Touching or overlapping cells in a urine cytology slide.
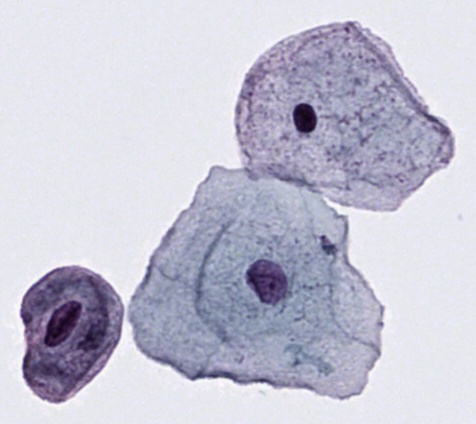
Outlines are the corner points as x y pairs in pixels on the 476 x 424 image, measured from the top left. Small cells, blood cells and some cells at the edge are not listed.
1. Superficial squamous epithelial cell: [264 52 247 71 234 106 234 133 244 168 251 174 310 188 340 206 392 212 429 176 450 164 456 150 453 134 444 121 428 112 428 106 412 82 404 76 385 41 358 22 334 22 292 34]
2. Superficial squamous epithelial cell: [212 166 197 188 189 207 179 215 164 234 158 248 152 252 143 280 130 300 126 317 132 329 134 344 146 357 174 368 190 380 230 378 238 384 262 382 276 388 310 390 338 400 358 396 368 382 370 368 380 358 384 310 365 277 348 259 348 221 292 168 272 164 249 164 240 168]
3. Superficial squamous epithelial cell: [82 266 60 266 29 287 20 306 26 344 22 374 30 390 48 402 65 402 86 386 106 366 122 332 123 301 102 276]
In this view: 3 superficial squamous cells.